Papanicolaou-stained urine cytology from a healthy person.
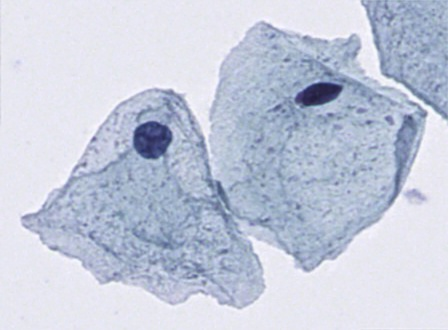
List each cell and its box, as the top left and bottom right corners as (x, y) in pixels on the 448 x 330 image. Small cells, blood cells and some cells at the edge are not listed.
Superficial squamous cell at (210, 21), (426, 271)
Superficial squamous cell at (22, 89), (264, 309)
2 superficial squamous cells.